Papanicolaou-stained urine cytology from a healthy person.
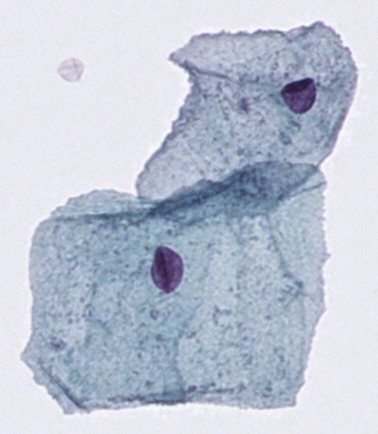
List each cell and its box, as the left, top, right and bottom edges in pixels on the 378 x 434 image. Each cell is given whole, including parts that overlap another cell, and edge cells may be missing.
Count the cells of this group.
2 superficial squamous cells.
1. Superficial squamous epithelial cell: left=135, top=21, right=357, bottom=219
2. Superficial squamous epithelial cell: left=21, top=159, right=329, bottom=413